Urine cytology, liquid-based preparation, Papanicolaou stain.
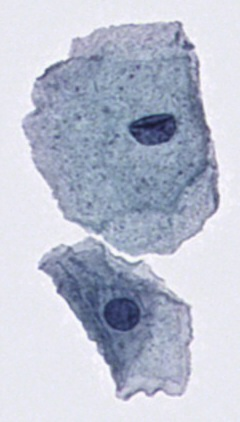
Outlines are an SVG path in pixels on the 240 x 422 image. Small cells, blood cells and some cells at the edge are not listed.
- d="M178 21L116 25L99 29L88 37L74 39L70 45L69 57L47 68L34 83L30 95L34 111L24 118L22 129L30 141L32 160L51 187L62 215L86 231L102 235L108 243L127 255L174 253L182 241L199 232L220 205L216 153L200 94V63L193 44L184 35V29Z": superficial squamous cell
- d="M50 249L40 259L38 268L52 278L56 291L69 304L108 363L118 399H130L138 393L150 397L161 393L172 397L182 395L190 379V343L194 337L192 313L188 303L178 297L150 265L132 263L120 258L94 237Z": superficial squamous cell
In this view: 2 superficial squamous cells.